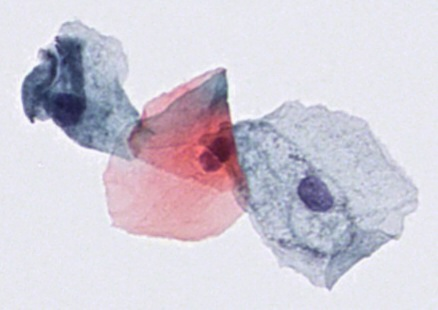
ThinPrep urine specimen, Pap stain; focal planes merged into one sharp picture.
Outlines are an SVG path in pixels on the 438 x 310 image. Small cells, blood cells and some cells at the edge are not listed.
Superficial squamous cell at d="M66 25L45 47L27 76L20 97L22 114L32 124L58 125L81 144L110 156L128 161L141 160L153 146L155 133L149 120L132 100L128 83L132 60L128 52L105 30L88 25Z"
Superficial squamous cell at d="M225 70L215 69L185 83L155 109L145 113L129 133L122 151L107 161L103 171V185L109 217L117 229L140 237L204 241L221 234L250 211L255 200L251 175L242 161L239 137L231 121L229 81Z"
Superficial squamous cell at d="M288 101L261 119H245L220 131L204 149L201 165L206 171L222 175L235 201L248 213L255 231L283 267L299 272L321 288L329 289L357 261L367 258L402 235L404 220L416 209L419 193L406 172L389 157L363 119L341 111H329L321 105L307 107Z"
Cells identified: 3 superficial squamous cells.